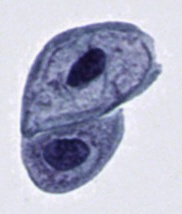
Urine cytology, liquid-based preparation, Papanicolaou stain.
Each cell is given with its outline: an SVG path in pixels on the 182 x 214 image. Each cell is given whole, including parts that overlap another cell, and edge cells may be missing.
- d="M148 34L129 23L108 21L67 29L52 38L33 61L25 83L21 103L23 137L34 139L43 135L71 134L89 118L109 113L144 92L161 75V65L155 57V45Z": superficial squamous cell
- d="M115 109L67 113L51 120L36 132L25 135L21 141V161L31 181L43 192L60 195L97 177L115 155L123 138L125 119Z": superficial squamous cell
In this view: 2 superficial squamous cells.